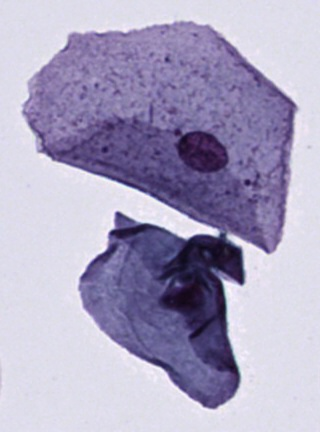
Papanicolaou-stained urine cytology from a healthy person.
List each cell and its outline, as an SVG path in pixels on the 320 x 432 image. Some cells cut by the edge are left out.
Superficial squamous epithelial cell at d="M30 78V96L22 112L36 136V148L56 162L70 164L148 193L170 208L196 221L238 236L260 250L275 251L282 240L286 224V198L292 180L290 155L294 142V118L298 108L281 89L246 61L214 28L184 21L136 28L127 32H74L65 48Z"
Superficial squamous epithelial cell at d="M115 215L104 250L80 273L79 289L83 310L91 316L96 327L122 350L164 370L179 390L196 405L207 411L221 409L233 400L241 385L237 357L227 336V306L221 281L233 282L240 288L244 286L245 252L234 242L212 233L187 238L179 232L156 226L142 217Z"
Cells identified: 2 superficial squamous cells.